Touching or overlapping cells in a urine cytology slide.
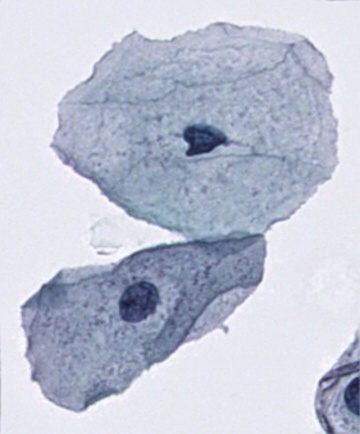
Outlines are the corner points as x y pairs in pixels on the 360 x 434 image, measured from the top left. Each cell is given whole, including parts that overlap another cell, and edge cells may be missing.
1. Superficial squamous epithelial cell: [132 32 116 43 95 64 90 78 66 93 58 105 58 127 52 139 53 152 77 174 97 184 109 200 128 215 172 231 186 240 228 253 256 237 262 237 270 225 288 218 300 209 319 185 333 174 338 163 338 124 330 103 330 91 334 80 324 55 306 38 287 31 239 27 232 23 210 24 166 41 146 39 137 32]
2. Superficial squamous epithelial cell: [264 237 258 233 239 231 218 239 164 243 141 249 114 265 85 265 58 271 22 305 26 358 35 383 49 401 75 413 86 411 96 401 122 394 136 377 173 354 181 344 191 339 199 339 223 324 231 312 254 293 264 274]
2 superficial squamous cells.